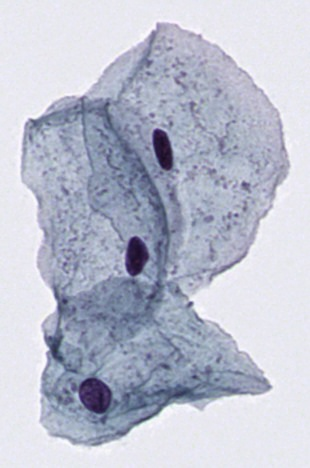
Urine cytology, liquid-based preparation, Papanicolaou stain.
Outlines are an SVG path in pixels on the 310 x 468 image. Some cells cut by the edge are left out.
Superficial squamous cell at d="M161 22L144 41L118 57L79 103L81 139L89 164L83 190L90 206L111 222L121 236L144 248L149 264L161 277L164 287L170 292L191 298L193 294L207 288L217 274L229 270L244 259L255 241L262 218L275 202L277 187L287 178L289 158L285 150L281 118L249 74L215 44L173 23Z"
Superficial squamous cell at d="M67 96L53 102L42 117L26 121L21 144V180L37 198V220L43 232L41 247L37 252V264L57 298V314L63 322L78 324L97 348H104L135 337L149 328L167 295L176 294L186 298L169 284L170 270L180 255L185 231L180 218L167 204L165 187L145 150L138 141L124 132L110 106L85 96Z"
Superficial squamous cell at d="M43 324L45 342L49 350L47 364L41 376V423L53 437L77 446H100L105 442L119 440L135 426L155 417L167 405L193 404L194 407L205 408L208 403L219 398L264 394L271 390V384L264 373L239 349L230 333L214 322L201 318L186 297L141 280H107L61 303L60 310L51 314Z"
3 superficial squamous cells.